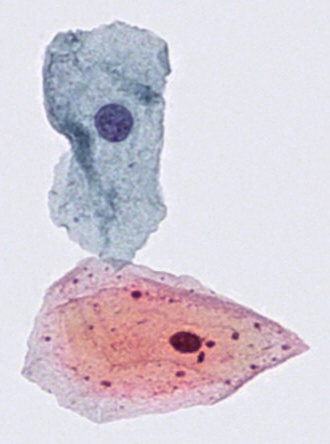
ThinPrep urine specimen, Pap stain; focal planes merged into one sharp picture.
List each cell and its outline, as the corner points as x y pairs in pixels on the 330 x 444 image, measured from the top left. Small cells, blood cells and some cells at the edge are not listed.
- [112 22 93 30 62 32 47 46 43 62 43 104 51 126 71 144 69 154 57 163 48 202 51 219 57 226 64 228 82 249 96 254 113 266 125 266 132 261 167 214 159 183 159 161 163 149 163 90 169 78 171 64 167 44 163 38 143 28 123 22]: superficial squamous epithelial cell
- [22 373 25 379 52 395 64 408 91 421 107 424 121 418 136 418 193 406 217 404 256 376 305 353 309 345 283 325 214 292 193 276 177 276 132 262 111 262 92 256 82 259 46 290 28 339]: superficial squamous epithelial cell
Cells identified: 2 superficial squamous cells.